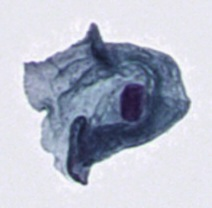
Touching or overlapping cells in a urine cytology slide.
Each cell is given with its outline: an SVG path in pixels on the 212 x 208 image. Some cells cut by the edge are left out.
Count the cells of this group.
Cells identified: 2 superficial squamous cells.
- d="M96 24L92 22L82 40L69 49L39 63H23L24 98L32 111L47 114L58 109H71L102 91L106 76L116 68V60Z": superficial squamous cell
- d="M169 55L132 44H106L95 34L76 56L68 60L58 78L56 93L46 107L40 132L41 146L58 158L56 164L62 173L79 184H86L92 164L126 148L152 141L185 116L190 108V100L182 84V74Z": superficial squamous cell